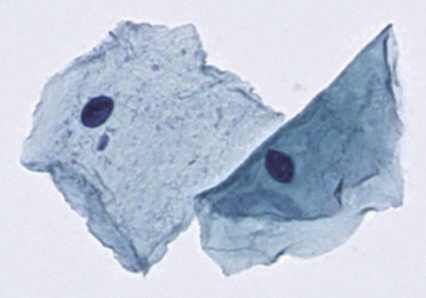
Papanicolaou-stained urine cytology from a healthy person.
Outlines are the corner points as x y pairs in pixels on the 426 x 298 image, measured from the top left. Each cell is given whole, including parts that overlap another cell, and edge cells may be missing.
1. Superficial squamous epithelial cell: [124 21 93 51 77 57 69 67 46 82 33 114 33 127 24 141 19 159 25 168 42 171 51 176 69 205 85 217 90 233 115 253 127 271 147 273 164 258 170 242 193 223 195 215 205 203 206 195 254 150 266 134 278 126 283 117 279 111 266 106 251 85 230 71 212 67 207 63 195 26 166 27]
2. Superficial squamous epithelial cell: [391 28 387 27 365 45 332 84 314 96 299 115 284 123 262 142 227 179 195 197 193 211 199 223 201 247 225 274 236 275 255 265 272 265 285 255 301 259 323 255 344 242 365 216 401 205 405 196 405 185 397 147 405 126 399 116 397 84 393 74 397 46]
Cells identified: 2 superficial squamous cells.